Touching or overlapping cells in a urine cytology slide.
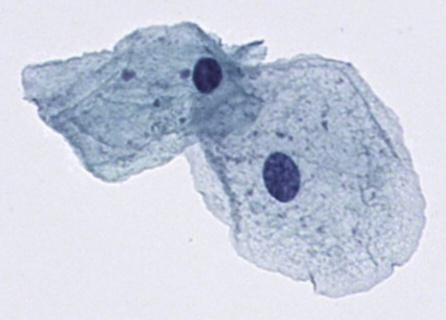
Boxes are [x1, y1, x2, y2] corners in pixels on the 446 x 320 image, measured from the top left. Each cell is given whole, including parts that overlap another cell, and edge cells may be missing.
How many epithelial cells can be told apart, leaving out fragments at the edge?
In this view: 2 superficial squamous cells.
Superficial squamous cell at [21, 22, 267, 182]
Superficial squamous cell at [187, 54, 425, 298]